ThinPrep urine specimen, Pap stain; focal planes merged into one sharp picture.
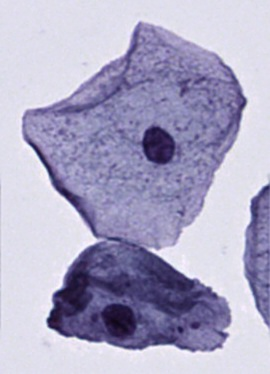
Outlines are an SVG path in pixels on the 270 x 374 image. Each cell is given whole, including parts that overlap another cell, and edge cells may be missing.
Superficial squamous cell at d="M139 23L133 32L130 47L122 58L102 68L69 99L49 107L27 110L21 132L23 139L34 149L47 169L56 191L76 208L96 238L143 249H166L176 243L183 229L200 213L213 175L239 133L241 113L247 104L234 73L216 54L157 25Z"
Superficial squamous cell at d="M47 315V327L57 334L91 343H107L124 349L172 345L185 351H217L226 343L231 325V309L221 295L200 281L185 276L143 247L123 241H101L85 249L66 271L63 287L53 296V307Z"
Cells identified: 2 superficial squamous cells.